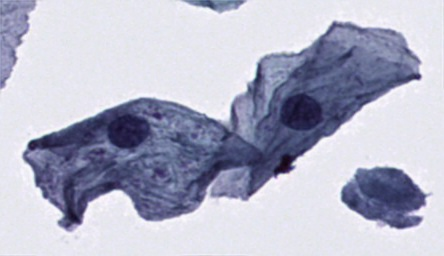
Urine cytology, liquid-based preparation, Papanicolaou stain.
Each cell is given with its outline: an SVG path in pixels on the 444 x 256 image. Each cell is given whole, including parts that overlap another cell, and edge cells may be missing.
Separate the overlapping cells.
Cells identified: 2 superficial squamous cells.
Superficial squamous epithelial cell at d="M403 32L399 28L363 29L332 23L325 34L312 45L288 54L269 57L256 67L250 84L235 98L230 107L229 135L217 148L202 178L204 189L217 198L238 196L248 202L254 194L375 101L395 89L419 82L422 79V69L419 61L410 55Z"
Superficial squamous epithelial cell at d="M262 157L253 145L233 133L220 120H214L177 102L140 98L120 104L70 128L34 138L22 155L34 172L38 190L55 207L60 208V226L67 232L80 228L89 202L112 190L126 192L139 214L148 220H164L188 214L202 204L208 188L218 174L231 168H258L262 164Z"